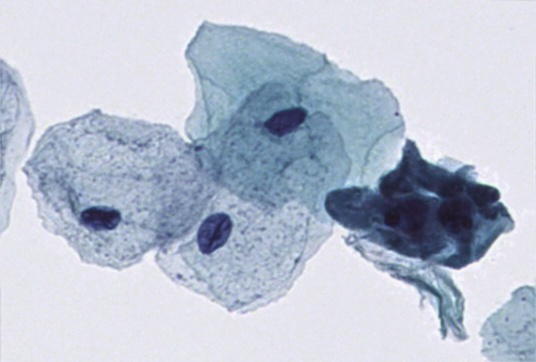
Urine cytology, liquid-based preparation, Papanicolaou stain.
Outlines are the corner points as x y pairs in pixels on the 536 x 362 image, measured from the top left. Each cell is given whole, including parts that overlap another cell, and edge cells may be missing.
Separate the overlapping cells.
4 superficial squamous cells.
1. Superficial squamous cell: [188 44 184 59 196 81 196 102 188 115 184 132 208 173 242 200 263 209 278 209 294 201 325 207 330 193 346 185 362 189 374 185 380 193 391 197 405 195 413 190 414 185 398 170 388 170 404 137 406 126 396 97 382 81 360 81 354 73 336 66 303 43 278 33 267 33 250 27 206 23]
2. Superficial squamous cell: [280 92 264 93 252 100 225 130 212 140 186 145 183 153 164 166 158 176 158 199 152 215 156 264 178 285 210 298 233 313 249 313 280 299 292 287 307 260 334 229 334 216 328 209 328 198 332 193 343 189 348 171 348 157 334 127 322 114 294 97]
3. Superficial squamous cell: [90 111 47 129 25 163 24 172 36 199 40 221 48 231 64 237 88 264 124 270 136 264 152 249 183 242 192 235 207 211 218 174 210 157 200 147 186 142 168 125]
4. Superficial squamous cell: [324 201 327 213 340 225 398 253 437 262 446 252 450 235 442 219 442 203 434 197 415 191 401 197 388 197 368 189 344 187 331 192]